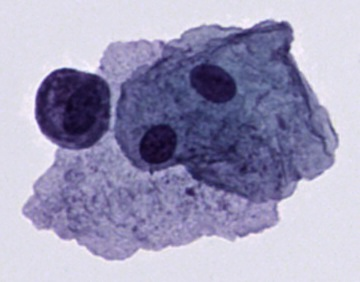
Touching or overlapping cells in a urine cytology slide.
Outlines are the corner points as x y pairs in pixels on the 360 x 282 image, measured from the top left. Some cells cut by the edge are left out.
Urothelial cell at [62 67 47 76 39 86 34 116 42 133 53 143 62 147 83 149 103 136 112 124 110 89 96 73]
Superficial squamous epithelial cell at [291 25 270 19 250 29 224 25 195 27 175 41 158 44 155 54 147 60 126 67 112 84 112 131 121 151 144 173 182 169 195 181 210 188 250 201 268 203 291 196 300 179 312 179 323 173 336 159 334 155 338 146 338 135 330 123 327 111 300 73 290 53 294 37]
Superficial squamous epithelial cell at [300 174 271 129 253 110 249 87 222 57 200 57 180 43 169 43 157 61 138 71 127 82 114 107 114 119 110 129 75 139 57 150 52 167 35 181 34 194 24 204 23 213 39 229 50 229 60 239 74 241 96 256 121 261 138 249 158 251 166 247 179 247 204 235 222 235 226 239 238 239 265 231 278 221 276 201 293 193]
In this view: 2 superficial squamous cells and 1 urothelial cell.